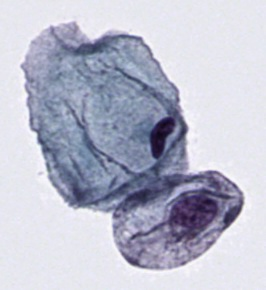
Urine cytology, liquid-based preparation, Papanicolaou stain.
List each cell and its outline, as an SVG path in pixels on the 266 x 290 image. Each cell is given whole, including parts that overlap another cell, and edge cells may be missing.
Superficial squamous epithelial cell at d="M47 27L35 38L25 55L23 75L29 107V125L37 135L48 177L59 195L71 207L102 213L134 211L165 200L184 182L189 171L187 122L179 104V92L165 76L146 42L137 35L121 31H109L95 41L90 40L74 23Z"
Superficial squamous epithelial cell at d="M243 191L219 171H202L193 175H143L126 190L113 211L115 245L125 260L139 269L166 271L182 267L205 255L236 222L245 205Z"
In this view: 2 superficial squamous cells.